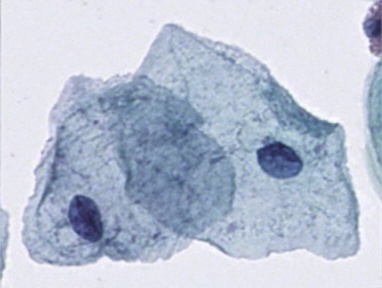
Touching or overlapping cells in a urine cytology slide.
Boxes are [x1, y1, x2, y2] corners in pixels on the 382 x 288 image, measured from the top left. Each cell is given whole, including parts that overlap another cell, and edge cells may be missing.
Superficial squamous cells: [115, 24, 361, 260]; [23, 74, 235, 266]
In this view: 2 superficial squamous cells.